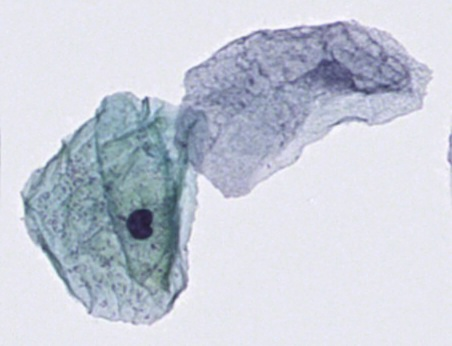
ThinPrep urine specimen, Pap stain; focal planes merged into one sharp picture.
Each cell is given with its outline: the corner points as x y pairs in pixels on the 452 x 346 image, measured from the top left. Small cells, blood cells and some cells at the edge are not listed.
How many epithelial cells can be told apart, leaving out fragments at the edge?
Cells identified: 2 superficial squamous cells.
Superficial squamous epithelial cell at [431 71 426 65 414 61 406 49 387 32 363 27 355 21 334 21 324 25 254 31 230 42 208 60 187 71 184 76 186 95 176 120 178 144 191 167 206 175 220 192 235 199 251 192 258 183 279 169 295 163 308 143 318 141 338 124 378 125 420 108 426 87 430 83]
Superficial squamous epithelial cell at [121 91 104 99 96 115 70 135 46 165 28 177 22 191 24 225 30 239 46 253 53 268 62 277 69 294 80 301 90 315 108 321 152 325 170 313 178 296 188 286 188 243 198 200 196 171 210 145 210 129 206 119 194 108 185 105 176 107 158 97 140 97]